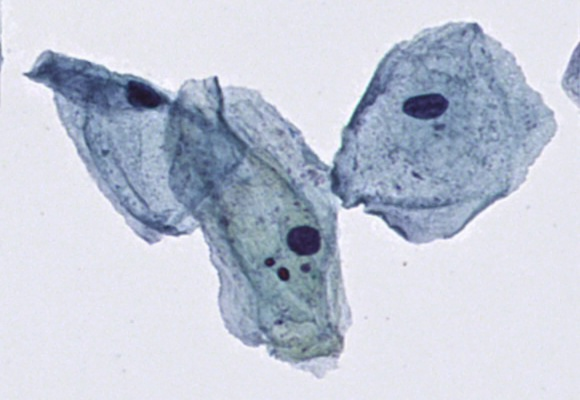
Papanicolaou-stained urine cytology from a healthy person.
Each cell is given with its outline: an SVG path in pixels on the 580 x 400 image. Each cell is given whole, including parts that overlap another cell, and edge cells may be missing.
- d="M38 56L28 77L53 89L60 120L75 142L80 157L100 192L141 239L154 244L166 236H187L214 217L220 204L223 181L241 161L244 147L230 132L220 112L212 114L209 112L202 94L196 87L186 82L174 97L143 78L116 74L98 64L54 52H42Z": superficial squamous epithelial cell
- d="M470 22H452L439 28H428L418 32L413 39L396 45L387 53L353 116L342 129L340 146L332 161L330 188L334 196L346 207L360 206L365 212L380 216L394 232L409 242L425 244L438 238H449L463 229L480 210L514 192L524 181L529 165L556 130L553 114L543 99L527 87L514 56L496 40L489 38L480 26Z": superficial squamous epithelial cell
- d="M187 81L174 99L164 124L166 174L170 188L196 220L210 247V258L220 274L218 301L226 328L244 344L263 346L272 357L292 366L302 368L313 360L338 361L344 349V338L352 322V315L346 302L340 268L338 204L331 172L312 152L297 127L256 91L242 86L223 88L216 76Z": superficial squamous epithelial cell
3 superficial squamous cells.